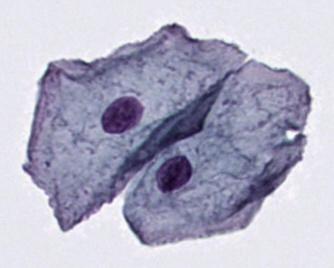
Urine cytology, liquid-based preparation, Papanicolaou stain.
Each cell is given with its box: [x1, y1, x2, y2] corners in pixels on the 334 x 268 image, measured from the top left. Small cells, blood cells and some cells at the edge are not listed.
1. Superficial squamous cell: [23, 24, 247, 232]
2. Superficial squamous cell: [121, 60, 311, 248]
2 superficial squamous cells.